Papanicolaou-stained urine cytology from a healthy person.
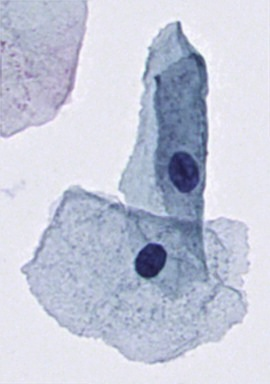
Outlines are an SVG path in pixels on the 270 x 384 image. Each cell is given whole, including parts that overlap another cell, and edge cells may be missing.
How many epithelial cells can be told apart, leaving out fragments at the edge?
Cells identified: 2 superficial squamous cells.
- d="M179 22L167 24L157 34L147 54L137 144L119 184V192L136 213L144 235L150 240L160 242L171 238L197 239L201 232L205 207L203 191L209 138V81L204 58L188 42Z": superficial squamous epithelial cell
- d="M23 266L31 294L63 328L83 338H99L134 362H168L197 346L221 340L229 328L245 318L249 308L245 296V275L249 270V230L244 223L220 218L201 224L191 220L167 218L131 208L114 196L87 192L79 186L69 188L59 199L48 226L40 236L34 256Z": superficial squamous epithelial cell